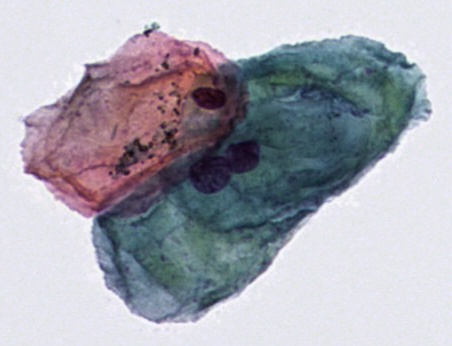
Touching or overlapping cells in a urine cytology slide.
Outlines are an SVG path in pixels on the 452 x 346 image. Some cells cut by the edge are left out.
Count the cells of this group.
4 superficial squamous cells.
1. Superficial squamous cell: d="M434 108L405 50L390 42L344 41L312 44L234 59L214 71L211 87L212 99L224 117L250 137L292 152H338L348 158L378 164L422 129Z"
2. Superficial squamous cell: d="M237 66L220 51L201 41L176 39L166 35L160 27H150L128 39L108 60L88 64L82 80L76 87L62 95L56 103L36 109L24 121L26 135L20 147L24 170L28 175L44 181L59 202L86 217H94L131 201H149L161 193H167L185 180L196 157L222 153L246 123L248 93Z"
3. Superficial squamous cell: d="M371 100L358 92L323 89L288 90L255 98L202 122L173 140L161 156L163 179L167 187L214 235L215 231H243L316 213L340 201L356 189L374 161L382 124Z"
4. Superficial squamous cell: d="M248 145L229 140H204L169 149L115 179L97 196L93 213L94 238L103 277L109 288L122 301L150 320L161 323H185L208 317L268 274L286 254L296 227L256 151Z"